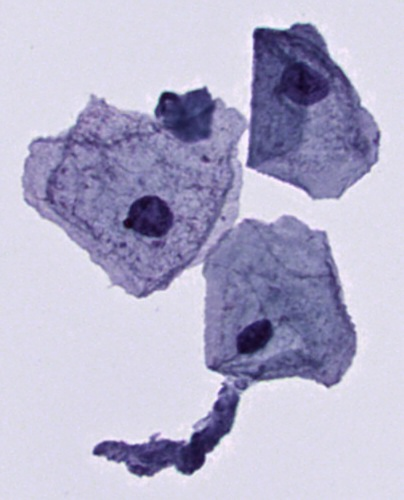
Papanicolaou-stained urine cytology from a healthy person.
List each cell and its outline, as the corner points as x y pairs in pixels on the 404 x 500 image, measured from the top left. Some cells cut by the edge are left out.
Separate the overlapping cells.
In this view: 3 superficial squamous cells.
Superficial squamous epithelial cell at [257 27 252 34 254 50 248 167 276 180 294 184 317 200 335 200 359 181 378 159 378 126 371 114 360 104 353 86 331 59 326 42 316 27 307 22 300 22 286 30]
Superficial squamous epithelial cell at [222 100 212 98 197 106 186 106 168 122 161 122 142 112 115 108 98 96 94 97 72 127 57 136 37 138 31 142 22 171 24 200 41 217 62 227 78 246 90 254 92 261 104 270 111 281 128 293 144 298 168 287 182 270 200 262 212 244 234 226 238 218 238 199 242 187 238 142 245 132 246 120 239 111]
Superficial squamous epithelial cell at [239 222 214 244 202 266 206 282 205 365 243 388 256 382 282 380 292 376 314 380 327 388 336 386 354 360 358 342 354 322 346 310 340 275 327 235 321 230 309 228 294 216 282 216 272 224 253 218]